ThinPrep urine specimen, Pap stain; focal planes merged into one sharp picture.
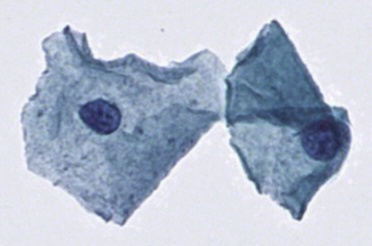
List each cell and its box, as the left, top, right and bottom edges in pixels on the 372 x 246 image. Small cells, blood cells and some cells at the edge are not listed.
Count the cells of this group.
In this view: 2 superficial squamous cells.
Superficial squamous cells: left=22, top=27, right=226, bottom=225; left=224, top=21, right=352, bottom=220